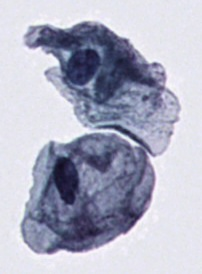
ThinPrep urine specimen, Pap stain; focal planes merged into one sharp picture.
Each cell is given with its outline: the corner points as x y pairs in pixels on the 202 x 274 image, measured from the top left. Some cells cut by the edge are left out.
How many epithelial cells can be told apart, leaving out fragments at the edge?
In this view: 2 superficial squamous cells.
1. Superficial squamous epithelial cell: [29 29 25 35 26 45 32 49 43 49 58 59 59 64 47 71 47 77 57 91 74 106 78 119 89 129 119 132 151 154 162 154 171 140 179 117 179 101 172 90 166 87 167 72 162 65 146 62 129 41 96 21 84 21 67 29 49 25 38 25]
2. Superficial squamous epithelial cell: [146 152 114 133 87 133 68 143 49 141 39 151 33 165 33 186 21 223 23 241 34 252 51 255 57 251 81 253 101 247 127 233 148 209 155 187 155 171]